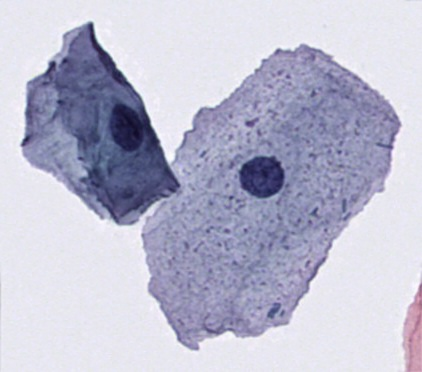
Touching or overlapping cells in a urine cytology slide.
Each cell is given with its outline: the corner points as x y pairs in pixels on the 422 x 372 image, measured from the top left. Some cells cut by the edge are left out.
- [85 24 64 33 60 52 53 57 44 73 29 82 25 109 25 138 21 143 21 150 28 163 49 172 69 186 94 213 117 224 131 226 151 205 174 195 179 189 179 182 167 163 142 100 100 46 95 36 95 26]: superficial squamous cell
- [321 50 303 44 294 50 278 50 224 103 216 108 201 108 193 120 193 126 185 132 171 163 175 184 172 193 155 204 143 222 141 237 151 274 149 294 159 303 171 328 187 349 195 350 205 339 233 332 241 338 253 338 263 334 267 328 287 325 299 300 306 295 309 284 326 260 334 240 349 224 349 220 362 211 371 196 385 186 391 168 393 142 401 128 399 117 380 93]: superficial squamous cell
In this view: 2 superficial squamous cells.